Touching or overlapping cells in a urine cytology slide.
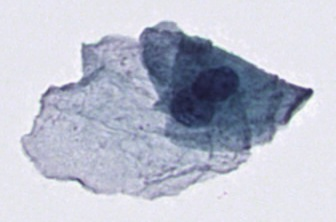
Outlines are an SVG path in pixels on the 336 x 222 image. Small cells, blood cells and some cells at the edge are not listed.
Superficial squamous epithelial cell at d="M136 39L140 61L160 95L161 108L170 119L168 135L176 145L190 151H248L269 143L278 129L292 119L312 95V89L287 83L276 75H270L236 55L226 53L204 38L184 35L176 23L170 21L148 27Z"
Superficial squamous epithelial cell at d="M225 53L200 37L186 36L172 21L158 23L136 38L114 33L95 43H88L82 49L83 77L70 85H54L47 89L40 101V111L31 131L22 137V150L48 179L77 181L92 193H122L147 201L172 197L196 183L238 169L249 159L254 144Z"
Cells identified: 2 superficial squamous cells.